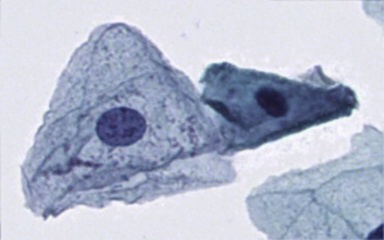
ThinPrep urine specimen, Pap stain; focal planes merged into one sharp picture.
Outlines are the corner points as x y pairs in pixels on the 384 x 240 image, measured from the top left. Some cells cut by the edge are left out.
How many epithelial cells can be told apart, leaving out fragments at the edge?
Cells identified: 2 superficial squamous cells.
- [200 137 206 151 231 156 240 150 257 148 282 136 296 134 311 126 348 116 356 110 358 101 355 93 345 86 333 83 320 70 296 82 276 74 247 70 228 62 216 62 207 68 200 88 202 105 218 124 202 128]: superficial squamous cell
- [130 24 114 22 96 28 73 54 60 76 50 100 50 107 36 132 22 168 22 189 26 205 42 218 54 218 72 206 102 208 114 202 144 204 164 196 226 185 236 178 236 171 228 160 236 150 234 133 228 120 208 107 191 79 173 67 141 31]: superficial squamous cell